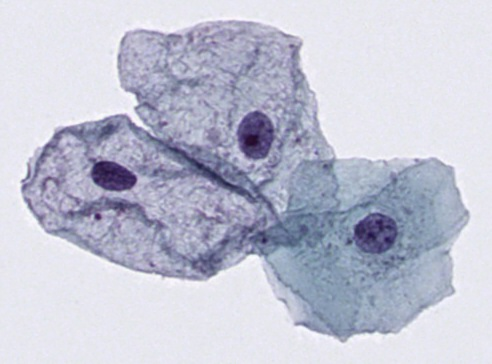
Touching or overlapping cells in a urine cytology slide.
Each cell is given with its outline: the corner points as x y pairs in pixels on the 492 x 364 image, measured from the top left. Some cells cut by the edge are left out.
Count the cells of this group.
3 superficial squamous cells.
- [126 33 118 50 118 76 123 89 136 97 136 117 169 153 188 168 251 198 266 211 270 227 264 240 256 247 257 254 264 254 288 243 294 232 337 209 338 180 334 167 336 156 318 126 318 104 308 86 300 59 301 39 271 26 244 20 202 22 171 34 141 28]: superficial squamous epithelial cell
- [28 160 28 172 20 189 26 205 43 229 51 235 66 238 104 260 136 272 184 280 207 280 250 254 262 255 271 248 278 225 276 213 255 191 237 180 220 176 205 155 182 150 154 138 150 132 134 123 128 114 116 114 92 122 59 127 54 136]: superficial squamous epithelial cell
- [440 160 424 158 371 162 352 158 314 162 295 172 290 180 288 210 258 237 254 251 262 258 264 272 273 292 288 308 296 325 341 342 346 342 354 334 366 332 393 334 408 326 421 311 453 295 454 265 450 248 470 220 470 214 460 200 454 170]: superficial squamous epithelial cell